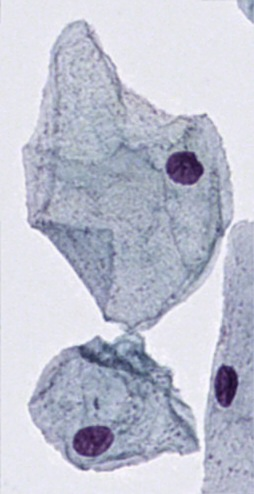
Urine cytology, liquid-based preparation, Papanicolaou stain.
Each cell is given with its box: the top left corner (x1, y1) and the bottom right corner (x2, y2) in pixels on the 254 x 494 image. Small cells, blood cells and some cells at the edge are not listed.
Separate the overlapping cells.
In this view: 2 superficial squamous cells.
Superficial squamous epithelial cell at x1=23, y1=19, x2=233, y2=331
Superficial squamous epithelial cell at x1=29, y1=331, x2=199, y2=473